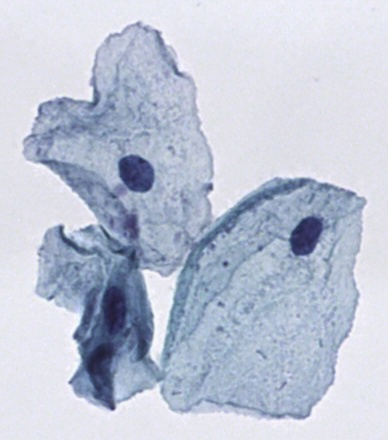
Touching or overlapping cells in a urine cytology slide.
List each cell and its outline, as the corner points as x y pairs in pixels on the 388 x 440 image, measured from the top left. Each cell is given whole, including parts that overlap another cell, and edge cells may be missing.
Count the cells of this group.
3 superficial squamous cells.
- [138 22 116 34 110 34 101 44 95 56 90 80 92 101 56 98 39 106 30 136 22 144 22 154 26 160 42 164 53 171 92 208 119 251 127 256 133 266 172 276 185 267 214 233 216 222 208 202 214 180 214 162 200 128 196 111 195 83 190 75 179 71 178 58 164 42 160 32 148 24]: superficial squamous cell
- [362 196 310 178 274 178 215 220 209 234 193 249 179 272 168 317 166 342 162 352 160 391 162 398 174 412 231 412 253 418 297 420 310 416 313 407 327 392 336 376 338 348 349 336 358 304 354 264 362 240 362 212 366 204]: superficial squamous cell
- [57 224 45 234 38 250 36 291 42 298 82 314 82 320 74 332 82 360 70 384 79 397 100 408 114 410 130 396 154 388 162 378 162 371 150 354 155 327 154 311 148 300 146 282 130 241 116 236 99 224 69 230]: superficial squamous cell